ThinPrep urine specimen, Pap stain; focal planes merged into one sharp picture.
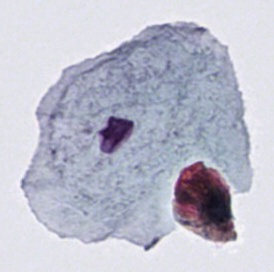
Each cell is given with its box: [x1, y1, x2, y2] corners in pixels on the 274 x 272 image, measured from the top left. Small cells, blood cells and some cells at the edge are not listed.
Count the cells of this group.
Cells identified: 2 superficial squamous cells.
1. Superficial squamous cell: [21, 22, 251, 250]
2. Superficial squamous cell: [171, 162, 237, 244]